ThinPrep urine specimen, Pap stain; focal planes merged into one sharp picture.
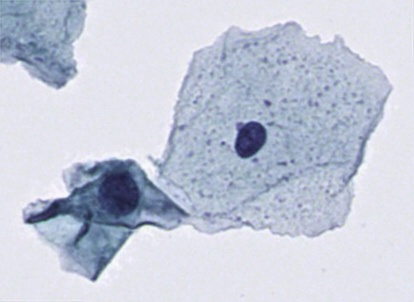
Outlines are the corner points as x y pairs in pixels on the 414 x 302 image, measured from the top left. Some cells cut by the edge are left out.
- [382 71 351 52 341 37 335 37 327 43 319 41 316 37 305 35 300 25 294 21 255 31 230 28 216 42 199 49 191 60 175 105 167 147 155 174 157 189 180 219 201 233 218 233 247 227 257 231 266 229 273 234 287 237 316 237 324 231 341 227 349 215 353 201 353 178 365 157 365 145 369 135 380 122 384 103 391 93 391 85]: superficial squamous cell
- [135 160 107 159 97 163 76 163 63 173 63 181 69 191 67 195 56 199 39 199 25 205 21 214 23 222 35 227 39 236 57 249 61 267 65 271 83 275 93 281 113 261 129 235 139 227 149 225 169 231 183 224 184 217 179 208 147 177]: superficial squamous cell
2 superficial squamous cells.